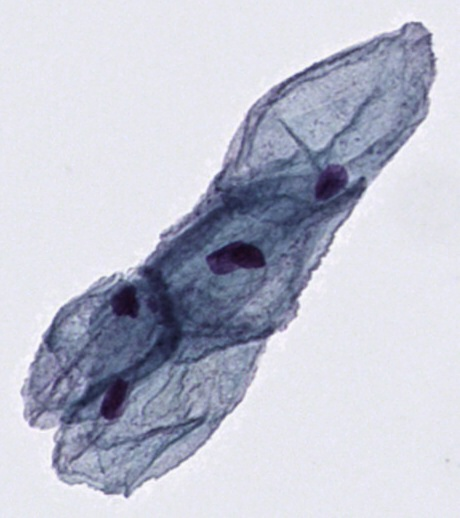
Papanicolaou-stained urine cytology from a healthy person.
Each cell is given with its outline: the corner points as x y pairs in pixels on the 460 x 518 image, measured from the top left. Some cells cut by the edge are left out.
Superficial squamous epithelial cell at [431 31 419 22 399 25 333 55 258 97 244 111 223 149 220 184 225 193 246 213 280 220 273 221 276 225 292 224 305 218 320 218 359 199 403 150 431 109 435 54]
Superficial squamous epithelial cell at [365 177 354 176 333 185 261 181 220 186 203 194 150 242 138 259 138 285 158 324 178 342 181 357 202 359 233 345 283 333 279 331 289 326 295 313 297 297 320 269 327 252 367 196 368 181]
Superficial squamous epithelial cell at [163 288 147 281 110 275 100 278 88 291 70 299 59 309 43 335 27 379 20 389 24 399 24 417 30 426 36 429 53 429 61 423 96 415 113 383 131 385 166 365 175 356 182 337 180 317 171 297]
Superficial squamous epithelial cell at [266 339 248 337 234 340 219 334 188 335 181 325 178 309 172 298 163 288 155 287 154 293 162 305 162 327 154 340 120 370 93 380 85 392 65 409 56 429 52 467 59 479 67 485 84 485 108 495 130 495 144 482 164 476 183 464 212 437 224 417 242 401 256 375 258 361 266 348]
In this view: 4 superficial squamous cells.